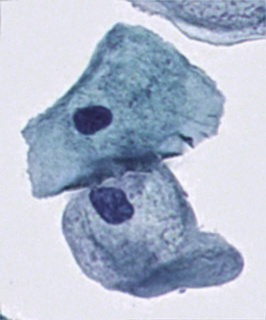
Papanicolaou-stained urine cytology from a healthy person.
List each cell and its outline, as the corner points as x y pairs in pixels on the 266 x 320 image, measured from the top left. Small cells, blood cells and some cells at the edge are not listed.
Superficial squamous epithelial cell at [221 90 204 71 188 62 174 46 153 31 125 23 112 27 95 48 86 70 72 89 47 112 34 117 23 128 23 137 29 144 27 170 34 196 50 198 63 192 94 186 115 174 145 172 165 158 177 157 198 146 218 132 225 108]
Superficial squamous epithelial cell at [85 170 81 182 72 191 66 204 61 227 71 253 82 270 107 290 139 298 158 298 179 290 225 284 235 280 243 271 245 260 237 248 215 232 199 230 197 216 187 192 153 149 140 144 129 144 115 154 95 160]
Cells identified: 2 superficial squamous cells.